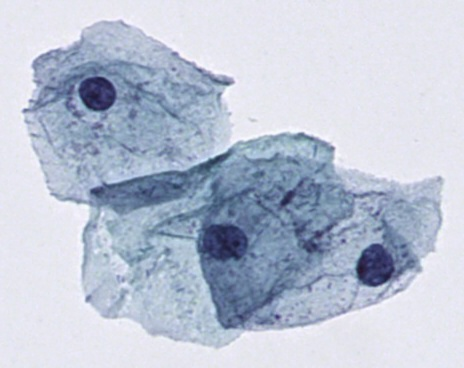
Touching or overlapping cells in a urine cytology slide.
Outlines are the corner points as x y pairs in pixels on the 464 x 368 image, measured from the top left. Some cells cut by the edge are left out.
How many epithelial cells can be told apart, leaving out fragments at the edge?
3 superficial squamous cells.
Superficial squamous epithelial cell at [33 61 32 74 36 81 36 90 22 116 32 147 42 166 48 190 54 198 127 214 142 206 154 206 183 198 199 198 207 194 232 139 230 114 222 100 224 90 234 85 232 78 226 74 206 71 184 60 159 41 126 22 96 22 85 29 74 44 46 52]
Superficial squamous epithelial cell at [333 146 325 140 302 132 268 134 236 142 217 159 187 172 161 172 104 186 92 197 90 216 82 230 82 294 85 300 106 318 126 316 136 320 147 333 212 348 221 348 234 342 246 330 262 330 275 301 302 289 317 278 330 248 334 230 354 212 354 199 342 178 342 172 334 166 336 152]
Superficial squamous epithelial cell at [442 178 429 178 422 182 405 184 355 170 326 168 303 181 275 206 261 206 249 200 232 203 227 212 238 236 236 237 223 228 206 228 198 238 200 268 208 283 217 314 224 323 238 331 285 330 324 322 348 312 374 306 404 292 422 271 422 259 436 244 438 230 442 225]